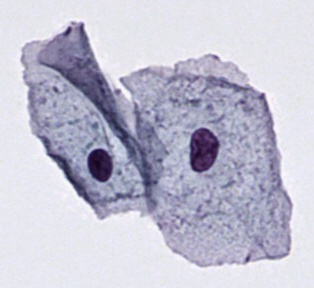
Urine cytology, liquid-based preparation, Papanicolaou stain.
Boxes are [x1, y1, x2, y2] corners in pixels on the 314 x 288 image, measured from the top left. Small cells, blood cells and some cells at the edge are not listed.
1. Superficial squamous epithelial cell: [21, 22, 163, 218]
2. Superficial squamous epithelial cell: [121, 54, 293, 268]
In this view: 2 superficial squamous cells.